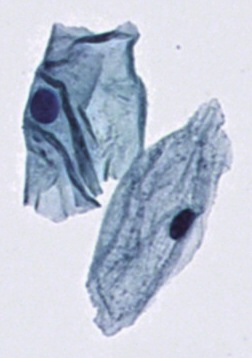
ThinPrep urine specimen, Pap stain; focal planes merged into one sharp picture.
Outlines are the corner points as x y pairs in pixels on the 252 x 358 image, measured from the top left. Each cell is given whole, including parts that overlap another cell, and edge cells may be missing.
1. Superficial squamous cell: [131 23 125 23 106 33 95 33 82 27 57 23 50 32 44 58 36 69 22 119 26 145 24 203 47 219 60 223 72 215 96 210 100 207 98 199 104 181 122 181 146 163 144 129 148 119 148 93 134 67 134 47 138 41 138 30]
2. Superficial squamous cell: [216 99 204 103 182 128 146 147 142 157 118 183 106 207 86 281 86 289 96 307 96 324 104 335 116 335 120 329 132 325 160 287 190 263 204 241 206 217 216 199 220 177 234 161 231 141 224 131 222 107]
2 superficial squamous cells.